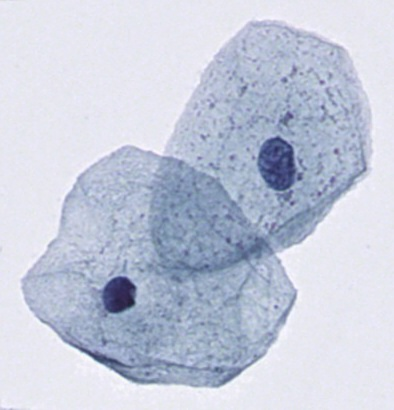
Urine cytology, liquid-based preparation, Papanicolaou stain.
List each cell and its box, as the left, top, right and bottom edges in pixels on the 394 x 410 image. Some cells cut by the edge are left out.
1. Superficial squamous epithelial cell: left=151, top=21, right=373, bottom=277
2. Superficial squamous epithelial cell: left=23, top=145, right=297, bottom=387
2 superficial squamous cells.